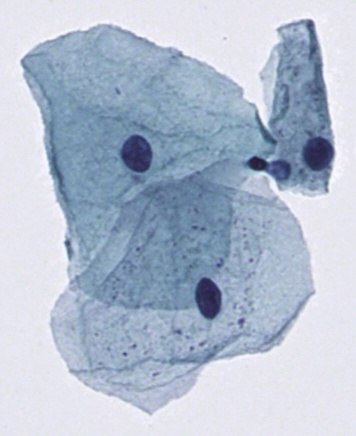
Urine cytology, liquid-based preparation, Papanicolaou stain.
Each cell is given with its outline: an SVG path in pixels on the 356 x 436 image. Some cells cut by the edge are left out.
- d="M305 18L289 22L279 28L278 42L270 52L260 77L266 89L268 131L266 150L253 160L252 165L267 170L279 189L296 190L305 196L316 198L324 196L328 190L336 152L322 72V51L316 27L311 19Z": superficial squamous cell
- d="M38 44L22 58V69L42 112L48 168L54 183L56 200L68 223L66 252L72 286L86 296L124 308L181 310L192 306L199 297L202 286L219 271L228 252L234 224V192L249 179L263 176L268 168L270 139L262 126L258 110L246 102L237 83L224 74L189 58L175 48H160L117 26L99 24L90 30L71 32Z": superficial squamous cell
- d="M255 162L246 159H225L180 180H158L122 205L105 244L90 264L67 283L50 314L49 325L59 356L66 369L81 386L123 400L154 415L177 401L187 388L195 386L213 364L261 355L284 339L312 298L314 271L304 230L294 220L287 205L271 192L264 174Z": superficial squamous cell
Cells identified: 3 superficial squamous cells.